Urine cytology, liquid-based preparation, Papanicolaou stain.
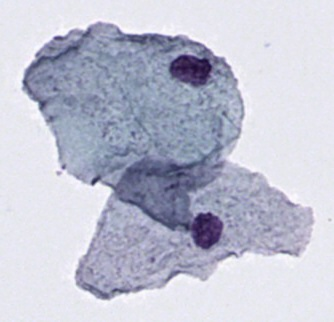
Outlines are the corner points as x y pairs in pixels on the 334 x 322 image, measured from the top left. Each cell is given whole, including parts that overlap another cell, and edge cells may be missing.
- [53 38 26 68 22 88 26 95 39 105 42 115 54 130 58 144 57 156 67 173 88 187 97 183 107 185 115 193 117 201 137 204 146 216 168 229 195 230 198 223 191 211 190 194 218 182 245 123 245 107 238 80 228 61 193 41 170 35 127 34 112 21 98 21 81 31]: superficial squamous epithelial cell
- [75 284 79 289 102 301 110 301 127 293 159 289 181 273 207 279 215 273 218 264 245 253 283 253 299 257 305 253 311 240 313 212 309 207 289 201 261 174 230 161 205 159 181 165 163 159 147 159 127 169 106 200 97 219 90 245 77 265]: superficial squamous epithelial cell
2 superficial squamous cells.